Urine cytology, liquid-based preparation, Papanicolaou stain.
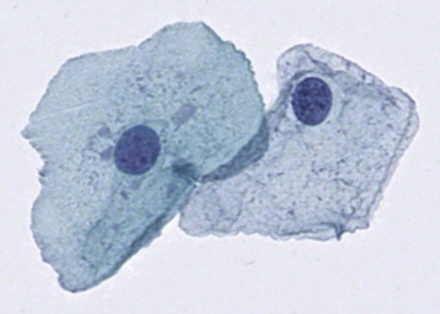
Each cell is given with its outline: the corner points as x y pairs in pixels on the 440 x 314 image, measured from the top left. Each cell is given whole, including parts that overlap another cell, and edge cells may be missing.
Superficial squamous epithelial cell at [415 103 402 90 384 84 348 59 305 43 293 46 281 54 276 62 277 96 265 111 258 129 233 155 207 166 193 161 179 161 174 165 174 175 184 189 180 197 178 215 181 228 194 237 228 237 244 233 266 235 272 239 333 241 344 233 365 230 382 201 382 195 400 157 419 129 420 121]
Superficial squamous epithelial cell at [204 22 183 21 170 24 135 47 87 53 68 60 48 85 42 101 23 129 23 138 44 159 40 169 42 189 30 216 32 235 42 253 42 259 55 268 60 287 69 293 81 293 94 288 115 274 132 255 152 243 176 213 188 205 196 183 223 175 234 175 262 157 268 149 268 117 251 61 236 45 219 38]
In this view: 2 superficial squamous cells.